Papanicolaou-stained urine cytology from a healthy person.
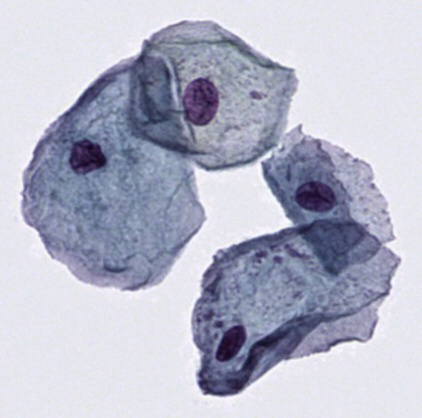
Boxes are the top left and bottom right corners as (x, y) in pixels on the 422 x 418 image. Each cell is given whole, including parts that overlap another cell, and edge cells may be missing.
1. Superficial squamous cell: (123, 21), (299, 171)
2. Superficial squamous cell: (21, 54), (205, 291)
3. Superficial squamous cell: (261, 127), (393, 273)
4. Superficial squamous cell: (191, 221), (401, 397)
4 superficial squamous cells.